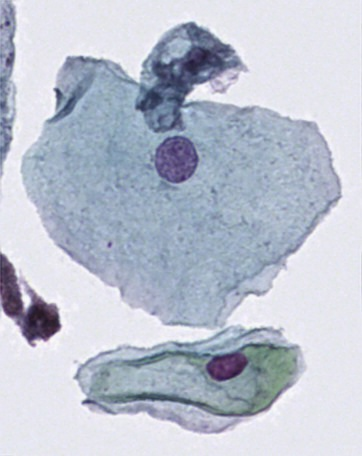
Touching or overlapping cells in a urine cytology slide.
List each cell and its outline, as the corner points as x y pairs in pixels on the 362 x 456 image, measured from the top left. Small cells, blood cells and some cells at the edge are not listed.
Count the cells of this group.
2 superficial squamous cells.
- [72 56 65 62 58 75 57 112 46 121 40 137 21 160 23 184 40 214 47 234 61 250 81 266 85 266 105 283 119 288 123 300 133 308 153 314 171 326 225 326 245 296 267 294 287 258 332 211 343 194 341 180 333 169 329 146 317 124 311 120 291 120 260 106 240 108 205 100 177 100 152 86 133 82 124 69 110 60]: superficial squamous cell
- [307 364 302 350 298 345 289 342 279 328 246 328 235 324 211 338 196 342 170 340 150 348 127 344 101 352 82 365 77 373 77 380 85 394 85 407 97 414 144 414 197 434 226 434 243 421 265 413 283 392 300 381]: superficial squamous cell